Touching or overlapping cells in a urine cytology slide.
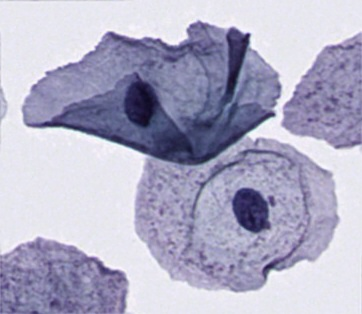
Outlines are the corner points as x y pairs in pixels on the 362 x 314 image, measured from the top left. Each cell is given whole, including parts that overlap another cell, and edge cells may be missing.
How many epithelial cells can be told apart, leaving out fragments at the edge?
2 superficial squamous cells.
1. Superficial squamous cell: [281 84 277 73 260 54 251 49 247 34 235 27 223 29 197 21 187 29 187 41 178 45 163 43 153 37 131 39 117 33 107 33 86 58 78 63 53 69 31 87 23 103 23 121 33 129 62 127 87 133 168 161 204 163 237 142 253 127 275 115 281 97]
2. Superficial squamous cell: [146 158 135 195 135 232 169 277 175 281 189 283 197 289 229 289 240 293 256 291 267 283 271 271 283 271 300 261 313 261 328 247 339 224 335 181 332 175 295 147 277 139 230 134 220 123 198 123 183 131 171 131 162 139 158 149]